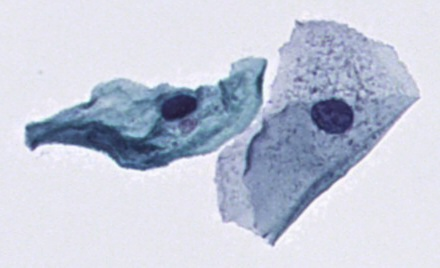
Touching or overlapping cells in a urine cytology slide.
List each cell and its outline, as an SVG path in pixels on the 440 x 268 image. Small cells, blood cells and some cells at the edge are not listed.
Superficial squamous epithelial cell at d="M266 61L260 56L243 58L232 66L230 74L220 84L201 86L196 90L176 88L172 84H160L156 88H149L123 78L100 84L94 88L88 102L60 111L44 122L29 124L24 132L26 145L29 148L44 144L80 146L106 154L120 167L130 170H153L180 158L208 154L218 150L232 137L242 134L260 112Z"
Superficial squamous epithelial cell at d="M345 24L329 20H308L294 26L291 39L278 54L280 68L270 88V98L264 106L259 126L238 145L232 143L223 148L216 160L218 208L223 218L228 222L248 227L269 244H274L316 196L354 168L420 96L416 82L393 47L368 40L358 30Z"
Cells identified: 2 superficial squamous cells.